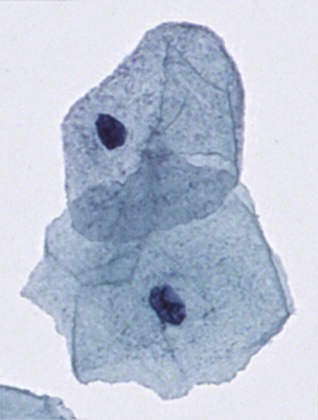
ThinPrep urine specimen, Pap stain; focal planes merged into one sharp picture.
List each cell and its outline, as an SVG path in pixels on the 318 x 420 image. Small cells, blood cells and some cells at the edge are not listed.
1. Superficial squamous cell: d="M208 27L187 22H167L155 26L145 34L137 48L97 88L74 103L63 118L61 142L65 158V194L69 203L67 218L83 237L110 246H131L152 232L212 214L239 184L245 140V93L239 70L227 53L224 42Z"
2. Superficial squamous cell: d="M157 148L123 185L93 188L70 201L67 212L46 228L42 260L31 272L21 294L55 318L59 334L69 343V355L77 380L83 384L95 380L135 382L151 389L165 400H178L187 395L196 384H223L232 381L246 367L254 353L279 332L295 306L283 264L269 248L255 212L253 198L238 177L219 168L199 166L175 152Z"
Cells identified: 2 superficial squamous cells.